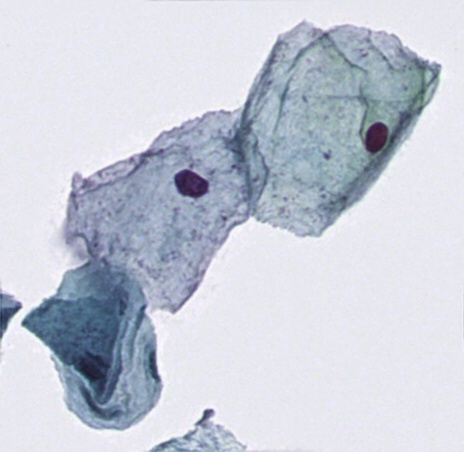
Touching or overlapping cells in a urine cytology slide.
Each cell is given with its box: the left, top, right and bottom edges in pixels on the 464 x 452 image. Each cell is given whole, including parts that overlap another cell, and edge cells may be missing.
Superficial squamous cells: left=232, top=22, right=442, bottom=238; left=59, top=110, right=268, bottom=312; left=24, top=260, right=164, bottom=430
In this view: 3 superficial squamous cells.